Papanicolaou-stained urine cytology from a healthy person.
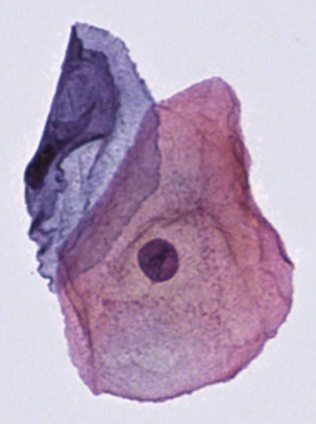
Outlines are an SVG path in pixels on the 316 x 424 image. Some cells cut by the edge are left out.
Superficial squamous epithelial cell at d="M81 22L74 25L70 32L66 58L62 64L46 128L38 150L24 172V202L32 218L28 236L38 248L36 270L41 277L55 285L95 265L108 252L134 212L155 191L160 181V122L152 95L140 78L123 41L108 30Z"
Superficial squamous epithelial cell at d="M222 78H206L151 107L108 186L58 251L50 278V289L60 302L68 356L82 381L94 394H111L139 402H165L204 386L222 384L244 370L258 356L266 342L275 336L291 310L294 264L280 235L262 216L252 197L248 181L252 158L242 134V106L231 85Z"
2 superficial squamous cells.